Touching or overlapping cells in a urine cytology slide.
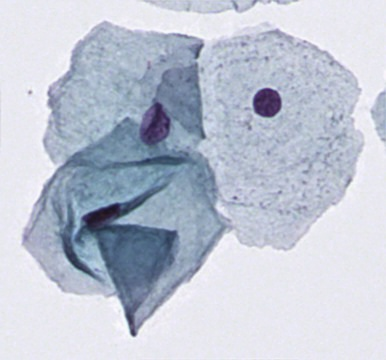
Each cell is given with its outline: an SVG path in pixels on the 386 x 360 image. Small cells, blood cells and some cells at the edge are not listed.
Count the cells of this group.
3 superficial squamous cells.
1. Superficial squamous cell: d="M203 39L201 43L183 35L127 32L111 24L100 23L77 46L71 69L62 79L49 85V109L52 113L46 128L45 150L62 173L67 188L83 212L130 199L169 179L193 161L199 142L207 135L198 82V57Z"
2. Superficial squamous cell: d="M261 25L248 32L211 41L189 66L172 68L160 78V87L151 105L152 122L143 136V146L153 169L190 196L206 202L218 224L234 234L239 243L256 249L270 245L278 251L286 252L302 241L307 231L327 209L336 207L343 199L362 145V137L354 131L350 115L360 92L355 88L351 73L335 60L271 25Z"
3. Superficial squamous cell: d="M125 122L67 160L54 172L33 206L21 240L25 250L63 292L119 297L125 306L129 328L135 333L181 284L202 267L218 241L230 230L231 222L215 208V176L201 156L195 152L155 151L135 123Z"